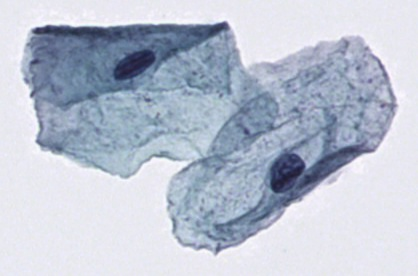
Papanicolaou-stained urine cytology from a healthy person.
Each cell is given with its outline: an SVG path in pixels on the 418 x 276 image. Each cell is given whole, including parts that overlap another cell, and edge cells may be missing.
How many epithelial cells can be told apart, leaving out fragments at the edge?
2 superficial squamous cells.
Superficial squamous epithelial cell at d="M279 106L276 97L243 68L233 28L225 22L125 24L106 28L59 24L39 26L30 33L23 51L21 73L31 88V98L39 120L37 144L47 152L68 158L79 166L97 168L122 178L133 176L149 158H166L175 162L205 160L213 164L231 160L252 147L272 129L279 118Z"
Superficial squamous epithelial cell at d="M361 37L347 36L319 42L279 62H259L247 69V92L217 132L209 154L179 170L167 186V213L172 220L173 236L178 243L186 248L207 252H220L225 248L239 246L272 226L291 204L300 201L323 183L333 180L342 167L362 154L376 151L395 117L397 102L389 75Z"